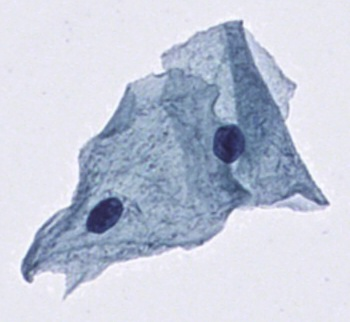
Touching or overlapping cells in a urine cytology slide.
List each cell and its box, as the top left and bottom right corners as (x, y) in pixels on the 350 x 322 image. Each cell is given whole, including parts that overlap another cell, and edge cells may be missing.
Superficial squamous cells: (161, 20), (331, 220); (21, 69), (251, 293)
2 superficial squamous cells.